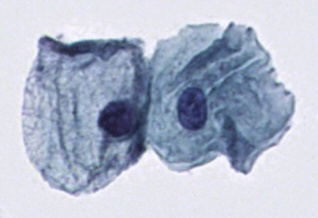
Urine cytology, liquid-based preparation, Papanicolaou stain.
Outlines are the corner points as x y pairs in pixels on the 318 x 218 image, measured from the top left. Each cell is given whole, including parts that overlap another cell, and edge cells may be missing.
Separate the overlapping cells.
In this view: 2 superficial squamous cells.
- [185 26 177 35 160 42 139 68 145 141 173 171 189 171 225 155 238 172 247 173 260 152 274 146 289 129 295 99 277 79 271 58 259 44 250 26 239 23 226 27 215 23]: superficial squamous epithelial cell
- [43 35 39 40 35 63 29 71 23 95 21 129 25 151 33 167 53 188 72 195 88 195 110 184 117 175 137 163 147 150 147 113 153 85 147 45 143 39 136 37 62 43]: superficial squamous epithelial cell